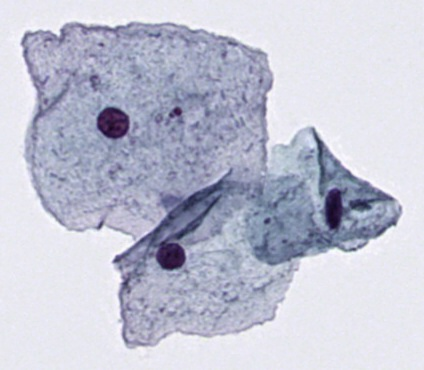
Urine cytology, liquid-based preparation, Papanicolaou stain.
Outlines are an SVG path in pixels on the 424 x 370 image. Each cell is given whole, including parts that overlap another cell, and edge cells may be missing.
1. Superficial squamous epithelial cell: d="M23 35L24 61L38 95L34 117L26 133L24 157L39 201L58 223L74 231L109 228L138 241L158 243L168 237H183L198 229L224 225L255 194L266 167V94L274 83L264 52L242 45L228 36L201 29H189L178 23H128L122 27L66 23L58 35L48 31H30Z"
2. Superficial squamous epithelial cell: d="M402 205L392 195L348 173L313 127L299 130L288 145H272L266 153L264 168L258 175H237L226 179L216 190L194 202L201 211L202 219L221 217L237 209L242 210L244 229L252 251L258 259L268 263H287L300 257L327 253L332 249L343 253H355L397 224L402 216Z"
3. Superficial squamous epithelial cell: d="M303 182L291 174L267 172L268 157L265 156L261 168L240 169L230 173L218 185L196 194L178 206L158 231L115 258L114 269L121 276L118 299L122 339L125 345L131 349L152 347L172 333L202 337L240 333L272 320L298 270V259L323 251L312 196Z"
In this view: 3 superficial squamous cells.